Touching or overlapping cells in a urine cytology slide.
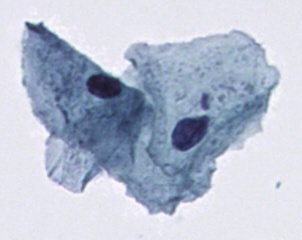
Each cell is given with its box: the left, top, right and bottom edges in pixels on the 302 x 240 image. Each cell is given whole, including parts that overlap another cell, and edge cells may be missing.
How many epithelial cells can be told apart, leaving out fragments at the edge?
2 superficial squamous cells.
Superficial squamous cells: left=20, top=21, right=146, bottom=193; left=62, top=30, right=281, bottom=214